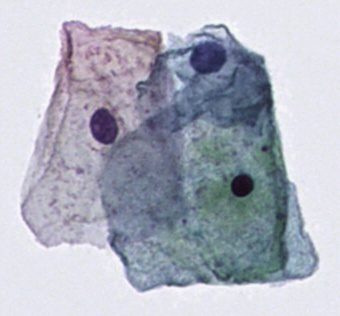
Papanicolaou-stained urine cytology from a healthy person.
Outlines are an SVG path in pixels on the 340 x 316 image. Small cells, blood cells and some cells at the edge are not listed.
- d="M263 57L246 48L226 25L210 24L187 36L170 32L166 51L155 59L146 79L137 84L134 127L149 140L159 143L168 139L187 122H206L220 130L236 126H254L271 86Z": superficial squamous epithelial cell
- d="M68 20L60 26V62L54 74V91L24 180L20 213L37 240L48 248L60 244L83 243L106 248L114 240H139L148 237L171 218L182 204L180 152L182 130L188 121V108L180 101V85L168 62L164 40L156 30L114 26L90 28L80 21Z": superficial squamous epithelial cell
- d="M260 56H248L220 76L200 78L184 85L168 106L149 115L138 130L115 144L109 152L100 177V198L108 220V235L111 246L124 264L127 280L139 291L149 292L162 286L186 288L192 284H284L304 280L317 271L320 262L318 252L304 227L298 192L286 174L272 87Z": superficial squamous epithelial cell
In this view: 3 superficial squamous cells.